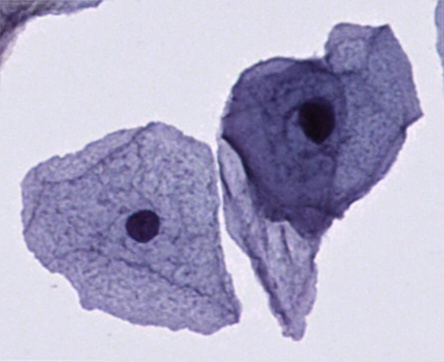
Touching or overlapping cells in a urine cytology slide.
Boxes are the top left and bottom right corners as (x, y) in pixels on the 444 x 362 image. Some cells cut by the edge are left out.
Superficial squamous cell at (218, 23), (424, 235)
Superficial squamous cell at (218, 57), (350, 341)
Superficial squamous cell at (22, 123), (242, 335)
In this view: 3 superficial squamous cells.